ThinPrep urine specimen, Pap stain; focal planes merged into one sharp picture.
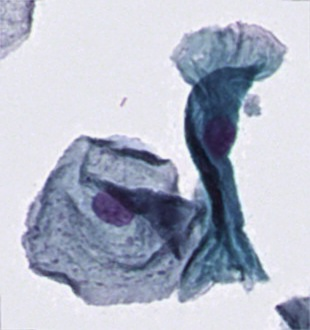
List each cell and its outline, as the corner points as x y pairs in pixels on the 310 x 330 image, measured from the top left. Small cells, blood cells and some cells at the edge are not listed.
Superficial squamous cell at [265 28 239 21 224 27 212 25 184 36 171 59 184 79 193 85 206 102 217 107 239 107 249 85 253 81 273 75 287 53 287 47]
Superficial squamous cell at [239 69 222 69 205 76 193 84 187 98 183 135 201 176 199 201 205 209 207 228 188 255 177 282 176 297 182 303 195 300 215 285 237 283 249 289 264 283 267 279 267 271 243 232 243 211 235 185 233 165 229 160 239 132 241 100 251 83 250 77]
Superficial squamous cell at [75 139 27 211 21 244 31 271 47 279 65 283 84 302 91 305 125 305 165 299 175 291 193 253 209 234 206 207 201 200 190 201 175 192 179 181 177 167 168 159 155 154 140 140 120 135 103 139 86 136]
Cells identified: 3 superficial squamous cells.